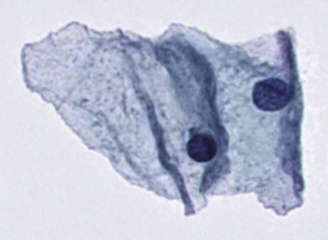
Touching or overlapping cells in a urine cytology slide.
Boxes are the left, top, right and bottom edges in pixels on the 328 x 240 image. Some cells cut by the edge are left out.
Superficial squamous cells: left=22, top=22, right=231, bottom=217; left=152, top=24, right=304, bottom=216
In this view: 2 superficial squamous cells.